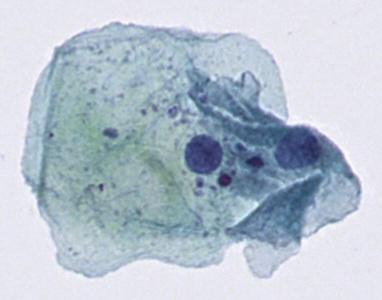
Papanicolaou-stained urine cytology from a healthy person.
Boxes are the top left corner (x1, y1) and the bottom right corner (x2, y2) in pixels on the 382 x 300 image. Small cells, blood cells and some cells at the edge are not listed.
Superficial squamous cell at x1=187, y1=69, x2=363, y2=276
Superficial squamous cell at x1=21, y1=22, x2=287, y2=278
In this view: 2 superficial squamous cells.